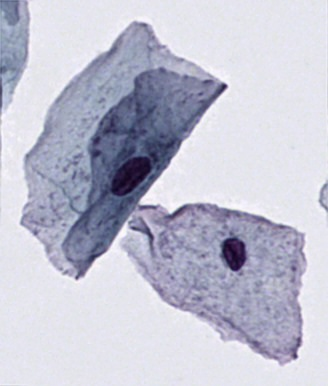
Papanicolaou-stained urine cytology from a healthy person.
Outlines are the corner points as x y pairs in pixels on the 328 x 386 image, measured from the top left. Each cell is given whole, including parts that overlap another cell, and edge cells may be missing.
Superficial squamous cell at [143 21 136 21 123 30 112 47 78 73 50 106 41 135 24 158 28 201 20 223 40 241 52 265 73 279 84 277 95 260 112 245 116 233 140 197 163 172 204 111 226 89 226 83 220 79 214 79 197 65 170 53 157 40 152 27]
Superficial squamous cell at [136 207 128 219 121 244 142 277 168 305 194 314 217 330 224 340 248 345 261 356 276 363 290 365 297 358 302 343 302 311 298 299 306 269 302 233 292 227 268 221 260 215 224 209 209 203 190 203 174 211 168 211 160 205]
2 superficial squamous cells.